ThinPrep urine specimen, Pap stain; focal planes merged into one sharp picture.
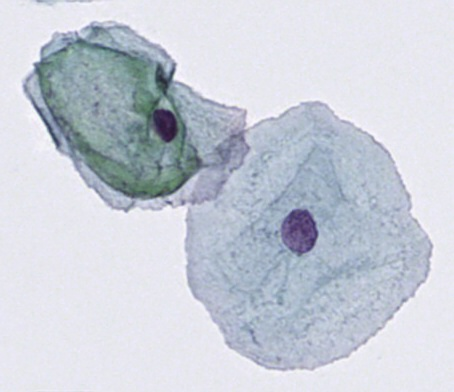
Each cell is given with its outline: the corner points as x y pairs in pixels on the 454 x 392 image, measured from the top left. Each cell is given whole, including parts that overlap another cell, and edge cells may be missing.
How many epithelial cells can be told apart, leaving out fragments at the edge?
Cells identified: 2 superficial squamous cells.
- [55 33 42 49 39 64 24 80 23 90 41 116 57 150 73 159 88 181 108 188 144 210 158 212 167 208 182 208 216 197 227 182 231 170 247 156 247 114 244 109 217 104 201 97 188 85 176 82 175 63 161 46 147 41 120 22 92 22 76 34]: superficial squamous epithelial cell
- [321 102 295 105 278 117 262 120 243 133 229 138 201 168 189 187 185 254 190 292 209 310 226 344 232 350 270 370 313 370 333 360 348 357 375 336 429 276 431 241 418 221 411 216 411 196 393 158 375 138 352 123 339 119]: superficial squamous epithelial cell